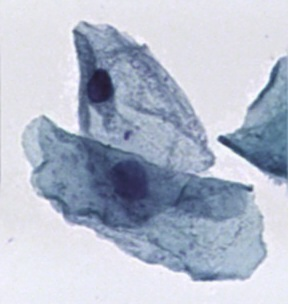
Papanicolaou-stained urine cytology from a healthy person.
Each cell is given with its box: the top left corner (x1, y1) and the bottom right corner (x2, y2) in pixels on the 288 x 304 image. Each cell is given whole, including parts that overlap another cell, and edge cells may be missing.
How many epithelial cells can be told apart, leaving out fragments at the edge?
In this view: 2 superficial squamous cells.
Superficial squamous cells: x1=72, y1=22, x2=215, y2=208; x1=22, y1=116, x2=268, y2=282